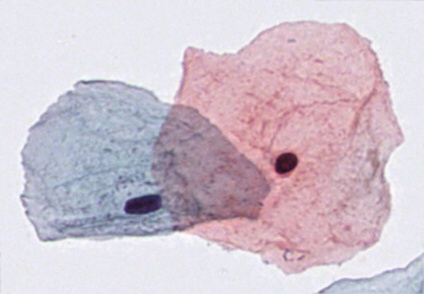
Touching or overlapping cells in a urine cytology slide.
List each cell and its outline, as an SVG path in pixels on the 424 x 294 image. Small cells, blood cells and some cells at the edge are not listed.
- d="M346 23H280L262 31L235 53H209L196 47L184 51L178 91L173 105L164 116L154 145V172L171 208L187 220L198 237L229 251H251L263 262L282 269L285 273H301L317 265L344 264L356 253L377 243L392 210L390 185L386 180L384 166L391 152L404 141V135L392 109L390 89L382 74L377 54L369 41Z": superficial squamous cell
- d="M22 151L24 191L20 200L25 215L44 241H105L116 237H159L172 233L195 231L202 223L254 216L260 211L270 187L264 171L246 159L231 140L203 114L192 107L168 105L152 91L122 81L78 82L51 104L34 123Z": superficial squamous cell
2 superficial squamous cells.